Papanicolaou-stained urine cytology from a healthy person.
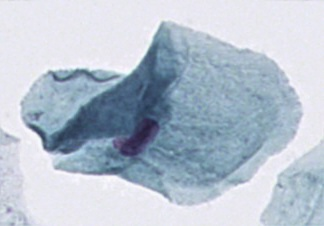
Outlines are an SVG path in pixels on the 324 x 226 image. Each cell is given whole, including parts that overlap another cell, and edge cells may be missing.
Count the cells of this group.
2 superficial squamous cells.
Superficial squamous cell at d="M19 111L20 123L40 140L52 156L69 157L107 141H138L154 135L170 119L168 101L175 84V73L171 70L128 73L77 69L44 76L35 74L25 86Z"
Superficial squamous cell at d="M166 21L158 27L141 64L114 89L100 94L79 108L62 127L44 139V146L54 155L52 164L59 171L84 175H117L153 189L176 205H199L216 198L234 185L246 182L263 162L283 150L294 139L302 118V106L283 71L263 54L230 46L202 31Z"